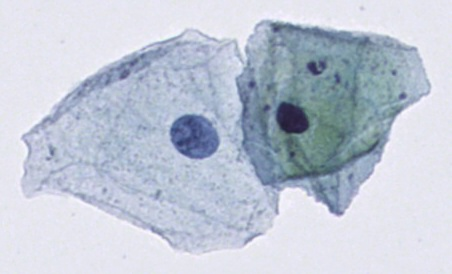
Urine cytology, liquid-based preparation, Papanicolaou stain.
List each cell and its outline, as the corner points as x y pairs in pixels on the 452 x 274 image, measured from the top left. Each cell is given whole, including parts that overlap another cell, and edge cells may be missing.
Superficial squamous epithelial cell at [260 21 249 37 246 45 246 66 238 78 246 156 256 177 266 187 276 191 299 187 326 205 332 214 340 217 346 213 354 195 380 161 394 119 406 107 430 91 420 54 412 46 378 33 337 31 270 19]
Superficial squamous epithelial cell at [238 40 215 39 190 28 179 38 144 47 116 60 83 82 55 112 24 135 28 156 24 163 25 178 20 183 23 200 32 196 79 198 99 212 163 237 171 250 183 256 204 255 219 249 242 249 253 238 271 231 272 221 279 216 278 184 273 167 273 148 261 117 257 84 250 66 238 50]
2 superficial squamous cells.